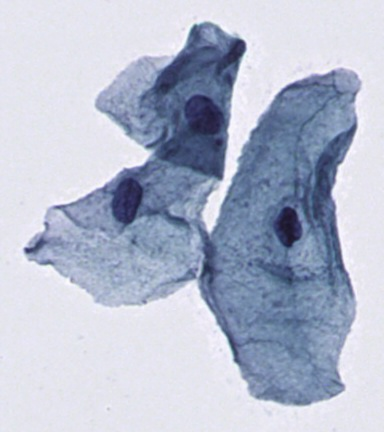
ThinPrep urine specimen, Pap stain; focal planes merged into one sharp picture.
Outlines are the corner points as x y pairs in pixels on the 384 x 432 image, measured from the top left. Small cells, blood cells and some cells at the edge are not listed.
1. Superficial squamous cell: [202 22 194 26 188 42 174 59 145 56 118 74 97 97 96 108 113 119 130 138 149 148 161 160 173 166 220 176 228 144 230 99 246 45 242 39 224 33 216 25]
2. Superficial squamous cell: [222 157 208 144 191 138 174 138 164 142 142 167 121 171 117 177 82 199 49 207 44 214 43 231 24 248 26 258 53 267 102 305 141 306 150 300 169 296 196 280 208 263 210 238 202 212 209 194 220 180]
3. Superficial squamous cell: [347 68 308 76 279 92 259 118 238 156 236 174 228 186 216 224 204 247 202 271 198 280 201 296 229 340 248 392 259 400 289 406 307 406 334 398 345 388 338 374 338 358 356 317 356 300 342 260 332 188 340 162 348 151 358 125 354 102 360 81 358 76]
In this view: 3 superficial squamous cells.